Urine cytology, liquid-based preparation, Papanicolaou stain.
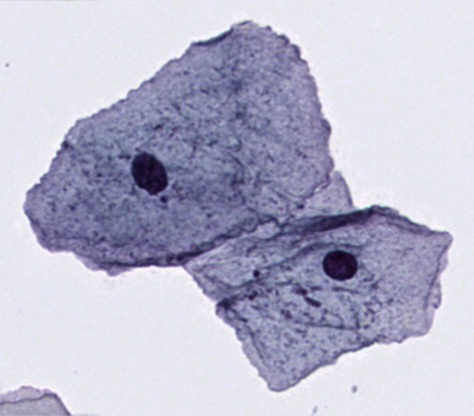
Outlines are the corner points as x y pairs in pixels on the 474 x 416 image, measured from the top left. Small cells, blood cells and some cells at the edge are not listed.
1. Superficial squamous cell: [301 50 290 39 275 30 251 20 237 22 221 36 193 43 185 54 167 62 153 78 101 112 79 120 62 140 47 174 25 196 23 210 39 244 51 252 72 252 93 270 121 274 131 268 147 266 188 267 196 259 207 256 223 245 247 238 268 242 297 239 307 232 313 221 351 212 353 204 347 186 330 194 332 185 341 176 336 173 335 162 329 154 330 124 321 110 317 84]
2. Superficial squamous cell: [339 168 329 169 298 191 236 216 193 248 180 253 180 261 190 281 205 295 213 308 290 327 303 327 335 319 352 319 367 326 374 318 378 305 374 279 364 260 364 249 369 234]
3. Superficial squamous cell: [450 233 421 226 387 206 372 206 359 212 322 214 285 226 259 245 261 262 258 268 242 284 217 299 215 313 234 330 248 360 262 375 267 386 275 392 283 392 317 369 336 363 348 352 371 344 397 344 427 334 431 330 433 315 443 302 439 278 441 272 447 268 447 252 453 240]
3 superficial squamous cells.